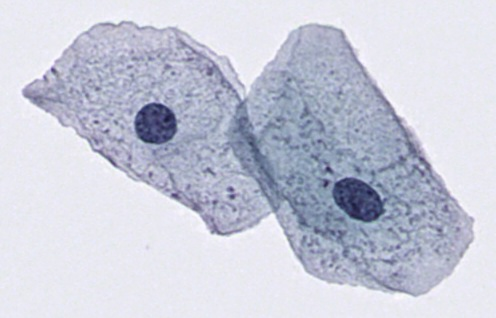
Urine cytology, liquid-based preparation, Papanicolaou stain.
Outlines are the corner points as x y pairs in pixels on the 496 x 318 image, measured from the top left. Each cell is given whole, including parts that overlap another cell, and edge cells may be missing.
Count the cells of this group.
In this view: 2 superficial squamous cells.
Superficial squamous cell at [22 90 27 100 73 129 88 141 97 154 114 166 194 210 215 235 233 235 256 226 276 209 278 189 274 173 258 145 256 131 246 107 246 90 228 58 210 51 175 27 138 27 130 21 118 25 99 23 79 36 46 75 32 81]
Superficial squamous cell at [304 24 288 35 277 55 252 84 247 99 230 127 230 145 240 165 256 180 276 213 276 219 288 243 311 276 327 283 360 285 374 291 420 297 454 271 472 243 474 224 430 165 420 139 412 127 397 115 370 73 362 67 343 32 330 25]